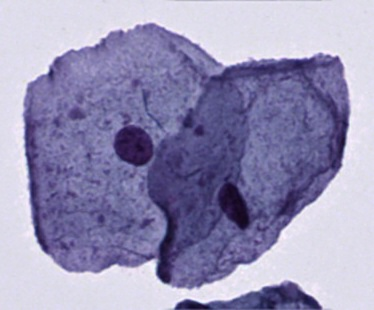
Touching or overlapping cells in a urine cytology slide.
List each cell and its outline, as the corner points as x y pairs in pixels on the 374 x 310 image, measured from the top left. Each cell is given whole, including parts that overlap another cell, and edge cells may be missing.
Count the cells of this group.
Cells identified: 2 superficial squamous cells.
- [155 23 133 27 129 31 112 31 93 47 67 51 54 60 48 74 35 79 27 87 23 119 25 155 29 169 31 223 41 249 61 268 71 273 99 273 111 265 131 269 141 267 157 259 172 257 185 247 202 240 218 221 219 189 234 173 249 138 247 102 238 85 207 51 183 35 177 35]: superficial squamous epithelial cell
- [339 58 333 55 316 55 311 59 243 61 229 66 207 81 199 103 184 127 161 144 147 176 147 192 167 221 167 233 163 237 157 261 157 277 164 284 182 289 197 289 225 278 239 265 253 263 274 245 285 225 323 193 343 163 349 125 349 90 345 83 343 64]: superficial squamous epithelial cell